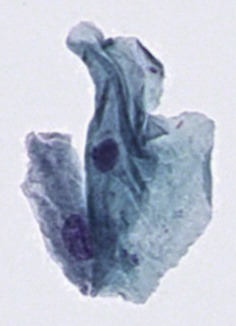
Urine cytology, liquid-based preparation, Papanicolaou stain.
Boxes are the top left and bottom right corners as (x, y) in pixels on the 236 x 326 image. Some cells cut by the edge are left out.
Superficial squamous cells: (66, 22), (214, 303); (20, 129), (117, 296)
In this view: 2 superficial squamous cells.